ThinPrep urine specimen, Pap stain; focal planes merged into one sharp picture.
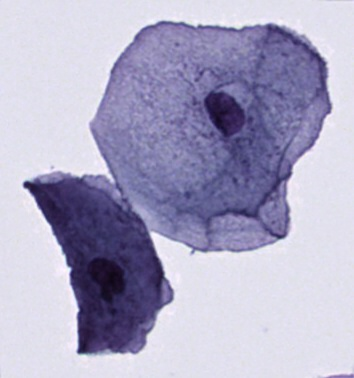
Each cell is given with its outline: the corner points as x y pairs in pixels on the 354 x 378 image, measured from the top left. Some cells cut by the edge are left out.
Superficial squamous epithelial cell at [138 32 133 43 115 61 103 100 89 125 110 173 124 195 151 230 199 251 252 251 283 238 289 233 291 226 285 185 295 161 312 147 321 132 324 118 331 111 331 99 327 91 329 71 319 51 301 34 289 27 273 23 233 29 193 27 185 23 161 21]
Superficial squamous epithelial cell at [27 180 24 187 33 195 41 213 51 223 69 265 69 281 77 297 77 349 80 354 108 355 142 351 157 319 157 313 173 298 173 289 165 277 145 221 136 214 120 190 103 175 77 177 62 171 53 171]
Cells identified: 2 superficial squamous cells.